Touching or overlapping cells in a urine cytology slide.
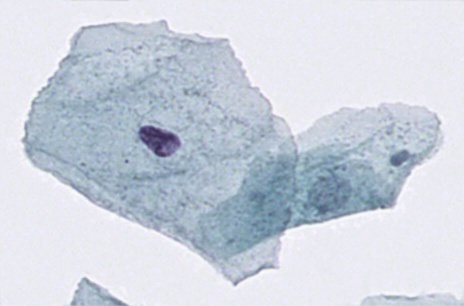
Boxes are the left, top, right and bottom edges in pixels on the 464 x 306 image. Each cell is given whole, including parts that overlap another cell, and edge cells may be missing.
Superficial squamous cells: left=24, top=21, right=296, bottom=283; left=218, top=103, right=442, bottom=249
2 superficial squamous cells.